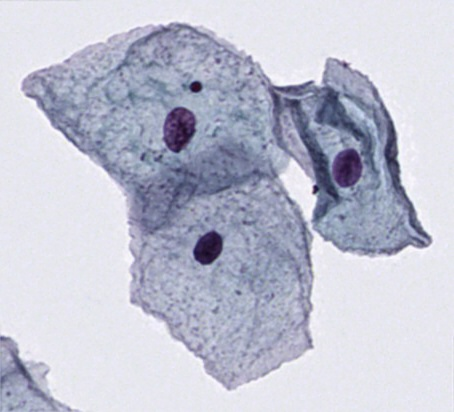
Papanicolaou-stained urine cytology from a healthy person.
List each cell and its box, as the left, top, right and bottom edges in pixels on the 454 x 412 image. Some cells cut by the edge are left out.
Superficial squamous cells: left=21, top=22, right=297, bottom=234; left=273, top=58, right=433, bottom=258; left=127, top=138, right=313, bottom=390
Cells identified: 3 superficial squamous cells.